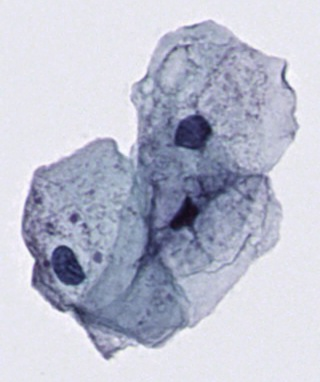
Papanicolaou-stained urine cytology from a healthy person.
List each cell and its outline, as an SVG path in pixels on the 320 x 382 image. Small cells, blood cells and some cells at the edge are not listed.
Superficial squamous cell at d="M214 21L193 24L163 35L149 60L145 75L134 82L132 88L135 110L141 122L134 200L149 225V249L152 256L164 270L179 281H189L200 275L244 234L262 184L300 130L296 113L297 94L287 79L288 61L252 50L239 41L228 26Z"
Superficial squamous cell at d="M200 113H195L192 117L167 116L152 131L141 135L132 144L129 151L128 195L114 230L109 252L73 308L74 318L80 322L112 332L135 344L162 347L180 330H190L202 322L237 285L249 265L274 247L282 214L270 179L238 166L220 145L212 122Z"
Superficial squamous cell at d="M37 165L30 191L24 201L21 220L23 238L35 257L30 276L31 287L63 313L71 315L80 326L135 338L149 349L161 348L170 338L182 332L189 322L191 302L179 281L170 272L161 242L156 236V186L136 169L131 159L125 158L119 152L117 142L108 137L93 139L51 163Z"
3 superficial squamous cells.